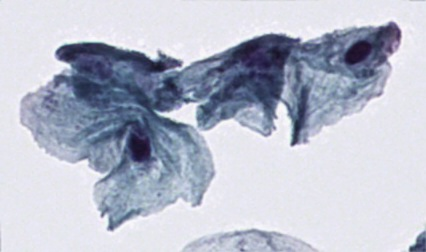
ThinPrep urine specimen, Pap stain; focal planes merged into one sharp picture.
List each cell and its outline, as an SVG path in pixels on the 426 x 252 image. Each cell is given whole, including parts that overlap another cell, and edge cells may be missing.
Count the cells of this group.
3 superficial squamous cells.
- d="M395 23L381 26H350L333 30L307 42L282 41L278 63L279 99L289 116L291 144H305L323 128L339 122L349 114L359 112L366 103L383 92L391 74L389 56L401 44V32Z": superficial squamous epithelial cell
- d="M20 98L18 112L24 133L49 161L61 167L80 165L99 157L142 159L153 156L164 127L159 107L142 81L117 60L95 53L81 55L65 62L52 78L39 87L29 89Z": superficial squamous epithelial cell
- d="M198 131L184 122L135 108L122 113L115 126L95 136L89 145L87 160L97 174H103L94 187L93 196L97 210L103 214L109 228L114 230L133 218L151 216L179 200H185L193 206L200 205L215 176V164L211 150Z": superficial squamous epithelial cell